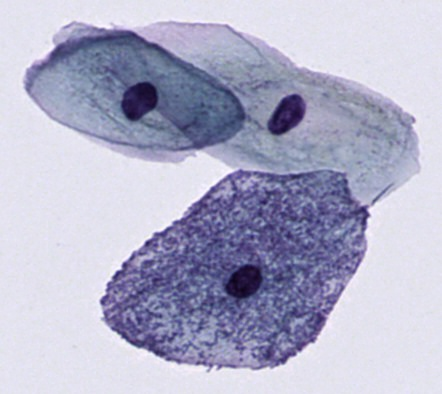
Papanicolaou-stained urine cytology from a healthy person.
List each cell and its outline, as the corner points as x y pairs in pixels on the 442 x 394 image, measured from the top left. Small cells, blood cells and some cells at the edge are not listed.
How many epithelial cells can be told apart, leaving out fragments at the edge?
In this view: 3 superficial squamous cells.
Superficial squamous cell at [23 77 23 87 28 96 51 119 132 159 181 163 191 153 208 149 235 135 245 117 240 101 223 83 155 43 143 31 117 27 99 29 85 23 69 23 57 32 55 49 33 63]
Superficial squamous cell at [139 32 147 49 147 75 155 92 157 106 166 120 195 151 203 151 237 171 259 171 267 175 299 180 315 199 336 205 354 203 369 207 402 186 421 169 415 119 392 100 365 85 298 67 259 38 239 33 229 25 165 21 143 27]
Superficial squamous cell at [367 209 353 199 346 181 335 171 314 171 286 177 258 171 229 173 194 202 174 225 151 237 123 263 101 297 103 320 116 334 134 346 148 349 175 363 239 369 268 369 282 365 317 339 347 283 355 275 367 249]